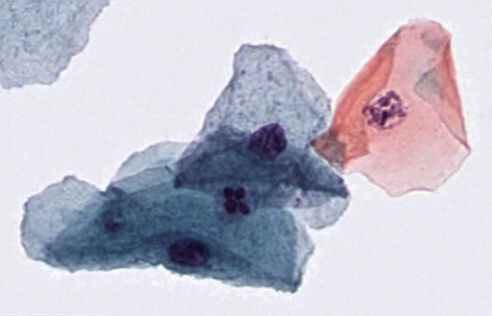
ThinPrep urine specimen, Pap stain; focal planes merged into one sharp picture.
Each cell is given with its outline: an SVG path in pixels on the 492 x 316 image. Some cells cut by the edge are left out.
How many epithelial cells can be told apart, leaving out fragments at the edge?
4 superficial squamous cells.
- d="M434 20H412L395 31L346 84L337 98L329 128L312 140L313 151L345 172H356L366 177L391 196L439 189L471 154L452 53V36L444 26Z": superficial squamous epithelial cell
- d="M244 44L234 56L232 77L205 116L199 137L184 148L174 168L175 183L179 188L208 195L227 220H244L262 208H283L294 212L300 221L312 228H325L338 219L350 200V193L337 172L344 168L347 155L346 146L332 128L330 100L311 74L300 67L283 48L271 44Z": superficial squamous epithelial cell
- d="M97 197L106 214L135 244L159 253L182 276L208 282L240 284L271 293L312 294L296 292L314 254L313 238L307 234L300 211L287 187L272 169L262 150L247 136L213 132L160 141L132 155L117 167Z": superficial squamous epithelial cell
- d="M24 206L20 240L28 256L55 268L79 272L114 268H151L163 263L173 238L182 231L177 216L185 206V198L177 187L168 182L138 192L113 188L102 192L84 180L68 176L32 196Z": superficial squamous epithelial cell